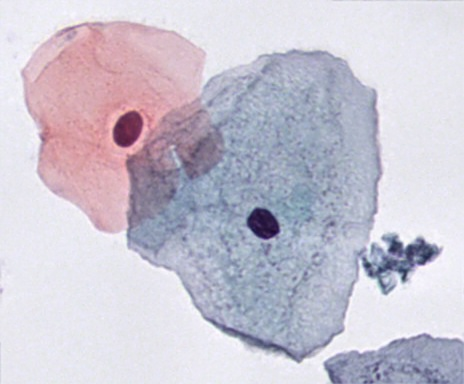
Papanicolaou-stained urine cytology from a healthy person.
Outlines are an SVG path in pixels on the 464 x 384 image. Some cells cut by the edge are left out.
Superficial squamous epithelial cell at d="M88 22L58 31L34 52L22 70L24 100L40 132L36 168L40 180L56 195L84 211L100 231L118 234L127 228L154 224L165 217L185 195L193 181L204 178L215 170L224 154V142L211 111L202 98V75L206 61L203 51L171 30H161L134 22Z"
Superficial squamous epithelial cell at d="M324 50H290L282 54H266L252 64L238 66L210 78L198 100L179 106L162 120L141 153L130 163V197L126 229L128 248L154 266L168 268L177 273L203 318L214 328L255 352L286 356L295 362H302L323 350L344 328L346 309L358 278V261L368 242L376 216V188L384 172L378 138L377 94L374 89L359 83L344 60Z"
2 superficial squamous cells.